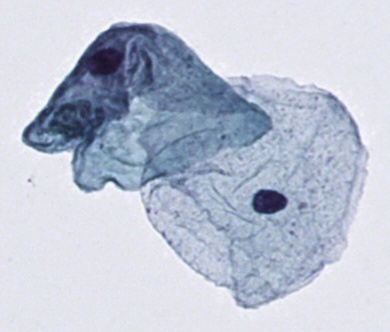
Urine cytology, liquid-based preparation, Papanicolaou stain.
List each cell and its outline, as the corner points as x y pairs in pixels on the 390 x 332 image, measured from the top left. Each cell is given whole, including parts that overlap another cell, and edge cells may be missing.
1. Superficial squamous epithelial cell: [23 140 28 146 40 152 73 150 73 180 86 192 97 192 109 183 134 192 151 180 201 167 221 150 245 148 255 143 268 130 271 121 263 108 245 100 232 81 226 82 211 72 193 50 171 31 158 24 118 22 104 31 85 50 77 68 55 90 45 109 29 124 23 133]
2. Superficial squamous epithelial cell: [267 74 247 76 243 96 213 121 188 126 175 132 168 132 162 124 157 125 154 130 157 139 147 158 145 180 139 190 149 222 181 260 208 281 230 289 234 300 242 308 259 308 302 289 314 281 327 265 343 256 349 226 355 219 367 180 369 152 359 137 357 124 348 109 323 88 312 84 296 84 288 78]
2 superficial squamous cells.